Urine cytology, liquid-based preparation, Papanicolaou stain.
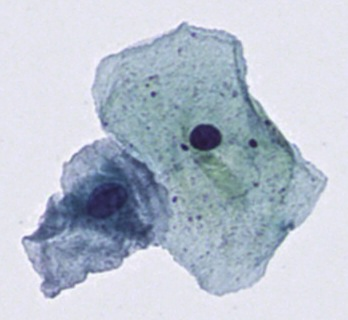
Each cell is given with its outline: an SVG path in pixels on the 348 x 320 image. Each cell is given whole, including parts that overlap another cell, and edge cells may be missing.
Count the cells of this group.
Cells identified: 2 superficial squamous cells.
Superficial squamous epithelial cell at d="M181 24L162 36L138 42L126 50L106 56L96 69L92 96L100 124L116 146V153L109 167L110 173L131 193L137 218L154 244H164L174 260L186 268L206 292L225 296L244 290L262 278L276 249L312 211L328 178L284 138L258 102L249 95L246 86L248 66L240 40L223 30Z"
Superficial squamous epithelial cell at d="M112 138H100L84 146L67 161L61 177L62 192L50 198L38 228L22 241L32 265L44 279L42 293L47 298H54L64 288L84 282L93 272L115 269L129 254L140 248L164 242L172 219V204L165 186L145 163Z"